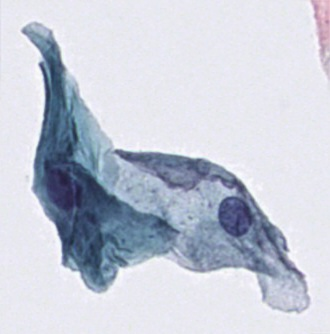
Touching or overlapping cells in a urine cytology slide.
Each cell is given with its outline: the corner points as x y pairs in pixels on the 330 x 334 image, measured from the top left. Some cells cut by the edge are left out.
Superficial squamous cell at [32 21 25 23 21 31 43 57 47 88 41 138 35 156 33 191 41 201 47 217 59 229 63 243 61 259 64 265 79 271 88 288 103 293 110 288 119 269 107 251 103 223 113 215 129 215 131 211 100 184 97 175 113 146 79 96 77 82 65 69 60 47 45 25]
Superficial squamous cell at [98 169 94 185 85 198 85 209 100 221 105 233 107 253 120 266 128 267 144 259 167 255 183 268 197 273 226 267 251 269 261 282 261 299 266 305 285 313 303 313 309 309 311 300 307 281 289 257 285 235 267 219 246 186 232 172 199 157 111 149]
2 superficial squamous cells.